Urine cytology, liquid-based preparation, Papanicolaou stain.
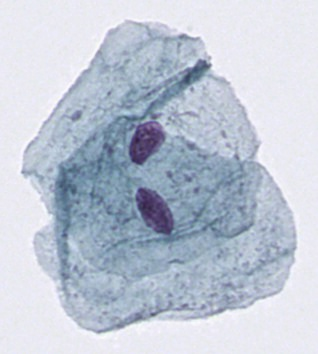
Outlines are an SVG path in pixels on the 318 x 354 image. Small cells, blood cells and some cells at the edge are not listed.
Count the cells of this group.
Cells identified: 2 superficial squamous cells.
1. Superficial squamous cell: d="M125 21L105 35L102 46L90 65L79 75L55 111L26 146L22 172L41 193L55 219L61 222L88 257L105 269L134 273L173 261L204 239H225L237 235L249 223L247 204L251 194L247 171L259 150V138L229 83L212 70L211 61L201 40L178 33L161 23Z"
2. Superficial squamous cell: d="M256 160L215 155L201 149L181 133L167 130L153 121L138 125H116L87 141L70 159L59 177L52 219L33 236V247L40 267L55 282L59 301L68 316L78 326L91 332L110 333L150 319H203L227 309H243L282 290L295 257V219L279 188Z"